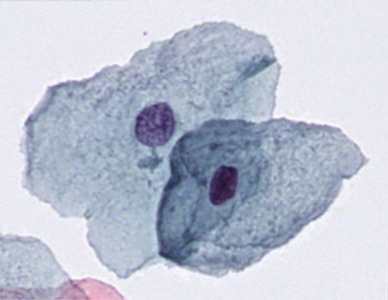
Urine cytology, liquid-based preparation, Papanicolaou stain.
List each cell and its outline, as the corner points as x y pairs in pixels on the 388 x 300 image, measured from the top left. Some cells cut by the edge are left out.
Superficial squamous epithelial cell at [262 35 239 28 231 22 204 22 186 28 166 41 151 44 131 57 126 68 109 66 87 79 54 84 44 92 40 104 25 122 22 152 26 157 26 168 22 175 23 186 38 199 49 203 60 216 86 219 89 244 103 265 119 277 128 278 162 258 178 264 198 240 212 232 233 207 253 195 264 179 260 138 262 124 273 116 276 110 280 66 271 43]
Superficial squamous epithelial cell at [352 140 336 127 284 118 260 124 230 118 214 118 196 126 177 143 170 158 172 174 156 211 156 238 160 254 169 264 215 278 244 271 259 261 266 252 279 248 294 238 336 200 343 181 357 173 366 162 365 156]
Cells identified: 2 superficial squamous cells.